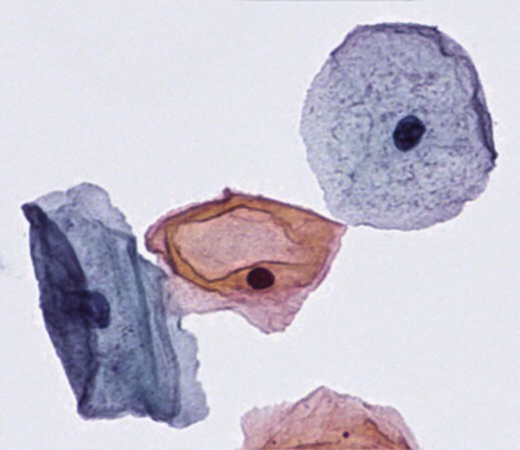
Touching or overlapping cells in a urine cytology slide.
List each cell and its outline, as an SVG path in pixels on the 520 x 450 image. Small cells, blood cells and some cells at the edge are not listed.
- d="M358 25L336 47L315 76L302 109L300 134L306 146L308 165L320 183L327 210L332 217L351 227L368 225L376 229L417 231L458 217L469 201L484 193L488 177L498 162L492 134V118L471 58L457 42L431 25Z": superficial squamous cell
- d="M149 227L142 241L145 247L156 255L163 280L158 288V300L162 306L180 317L232 311L263 333H280L294 321L306 297L328 275L329 268L339 253L342 238L348 230L344 223L330 220L314 209L234 189H226L210 200L172 209Z": superficial squamous cell
- d="M24 203L22 211L30 224L28 241L34 275L40 287V309L44 315V325L74 391L79 415L88 421L118 419L127 415L146 417L173 427H188L206 419L208 401L198 381L196 335L182 324L184 315L180 305L176 303L167 276L140 255L136 237L125 215L113 205L105 190L92 183H80L65 191H52L39 199Z": superficial squamous cell
In this view: 3 superficial squamous cells.